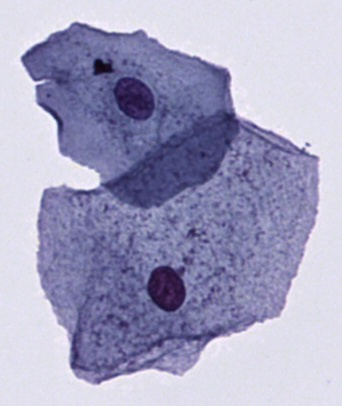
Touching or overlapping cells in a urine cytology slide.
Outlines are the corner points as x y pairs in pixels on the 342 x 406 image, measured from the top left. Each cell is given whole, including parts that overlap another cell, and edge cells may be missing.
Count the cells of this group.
In this view: 2 superficial squamous cells.
Superficial squamous epithelial cell at [23 55 23 67 39 83 35 97 42 108 55 117 59 127 57 143 61 153 75 163 97 171 110 192 128 205 154 207 188 187 205 183 212 178 227 155 239 120 231 101 231 74 224 67 187 53 167 49 152 40 145 31 109 33 83 23 75 23 58 31]
Superficial squamous epithelial cell at [318 157 301 150 273 131 260 128 233 113 220 113 199 121 189 131 161 143 137 165 108 179 101 187 89 191 65 185 47 188 41 197 37 217 37 272 43 293 50 301 55 317 69 332 71 371 89 383 102 383 111 377 143 369 183 375 193 367 211 339 241 333 259 321 280 316 291 282 301 263 307 238 317 220]